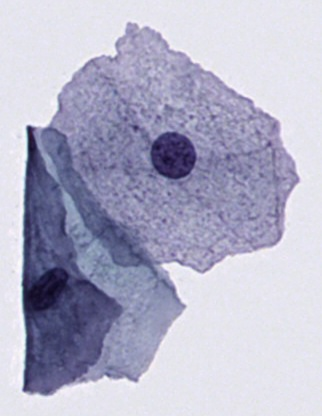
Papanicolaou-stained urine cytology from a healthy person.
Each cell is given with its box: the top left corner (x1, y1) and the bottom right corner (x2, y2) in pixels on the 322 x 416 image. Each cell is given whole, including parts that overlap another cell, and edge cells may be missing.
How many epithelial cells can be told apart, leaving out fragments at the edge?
Cells identified: 2 superficial squamous cells.
Superficial squamous epithelial cell at x1=41, y1=26, x2=299, y2=272
Superficial squamous epithelial cell at x1=23, y1=126, x2=185, y2=396